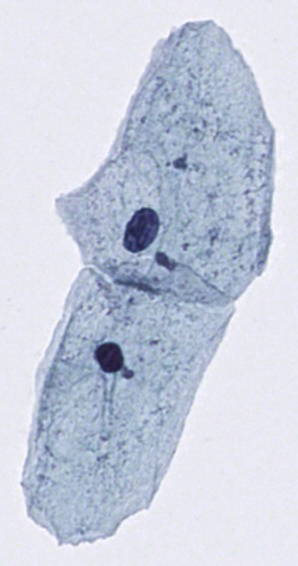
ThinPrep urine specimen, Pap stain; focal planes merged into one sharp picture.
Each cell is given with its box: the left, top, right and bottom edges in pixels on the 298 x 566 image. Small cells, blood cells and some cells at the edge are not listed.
Superficial squamous cells: left=55, top=21, right=277, bottom=307; left=23, top=266, right=233, bottom=545
In this view: 2 superficial squamous cells.